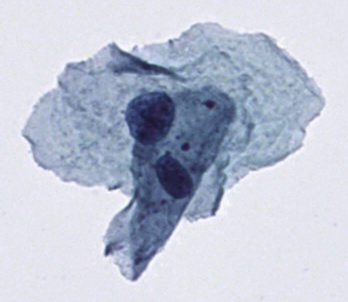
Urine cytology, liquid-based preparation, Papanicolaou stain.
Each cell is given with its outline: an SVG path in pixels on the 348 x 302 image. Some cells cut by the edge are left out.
1. Superficial squamous cell: d="M326 101L306 71L265 33H234L215 23H198L177 38L164 43L144 45L130 53L123 52L112 43L86 61H76L65 66L55 89L35 105L22 127V133L32 147L34 161L44 169L56 173L60 179L86 187L100 185L118 191L132 189L136 195L155 189L180 216L188 221H196L215 212L223 192L245 174L276 164L298 150L306 137L308 123L324 109Z"
2. Superficial squamous cell: d="M216 92L195 89L182 92L162 103L146 101L141 103L134 113V196L110 221L104 235V252L129 281H136L144 273L181 218L188 217L192 220L214 214L220 205L221 192L207 197L190 214L196 196L220 163L226 141L238 121V112L234 104Z"
In this view: 2 superficial squamous cells.